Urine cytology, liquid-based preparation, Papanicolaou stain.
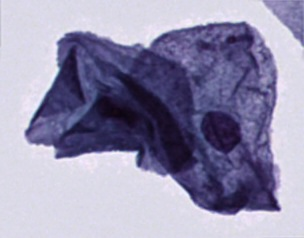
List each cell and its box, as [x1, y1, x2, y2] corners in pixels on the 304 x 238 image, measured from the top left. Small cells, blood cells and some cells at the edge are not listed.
1. Superficial squamous epithelial cell: [26, 31, 198, 175]
2. Superficial squamous epithelial cell: [128, 21, 280, 215]
Cells identified: 2 superficial squamous cells.